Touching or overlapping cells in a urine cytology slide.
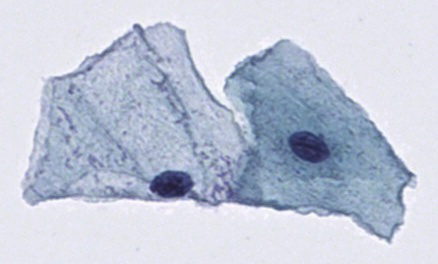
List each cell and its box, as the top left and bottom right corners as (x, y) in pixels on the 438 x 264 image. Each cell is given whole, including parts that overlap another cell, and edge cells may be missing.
1. Superficial squamous cell: (21, 22), (259, 208)
2. Superficial squamous cell: (225, 40), (417, 242)
In this view: 2 superficial squamous cells.